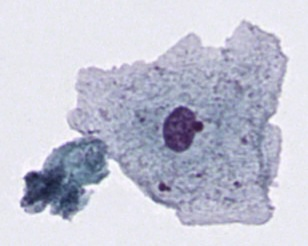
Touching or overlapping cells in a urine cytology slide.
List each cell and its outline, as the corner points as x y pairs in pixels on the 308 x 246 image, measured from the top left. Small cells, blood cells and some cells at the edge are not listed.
- [249 21 240 23 228 41 220 47 203 46 201 38 192 33 152 63 133 61 110 71 86 67 80 69 76 75 78 104 70 111 70 127 100 143 107 155 117 162 152 201 172 207 186 225 262 225 270 220 274 213 274 207 268 199 268 191 278 174 282 135 270 119 278 107 288 61 280 49 278 38]: superficial squamous cell
- [116 144 99 137 69 140 49 153 42 164 42 173 54 188 61 191 76 192 79 187 95 186 110 171 117 150]: superficial squamous cell
2 superficial squamous cells.